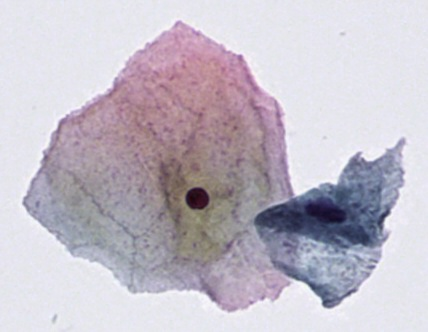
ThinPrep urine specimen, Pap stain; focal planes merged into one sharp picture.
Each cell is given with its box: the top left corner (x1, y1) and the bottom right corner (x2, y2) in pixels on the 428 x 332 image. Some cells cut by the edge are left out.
Superficial squamous epithelial cell at x1=24, y1=22, x2=302, y2=312
Superficial squamous epithelial cell at x1=256, y1=140, x2=406, y2=308
2 superficial squamous cells.